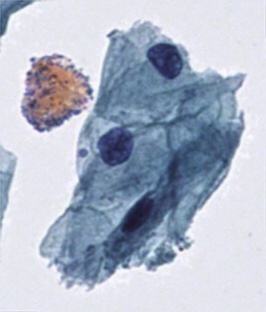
Touching or overlapping cells in a urine cytology slide.
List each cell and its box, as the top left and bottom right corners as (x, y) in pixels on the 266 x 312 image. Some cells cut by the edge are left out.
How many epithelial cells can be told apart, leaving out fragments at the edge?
In this view: 3 superficial squamous cells.
Superficial squamous cells: (95, 17), (231, 126); (42, 74), (244, 292); (105, 114), (246, 275)